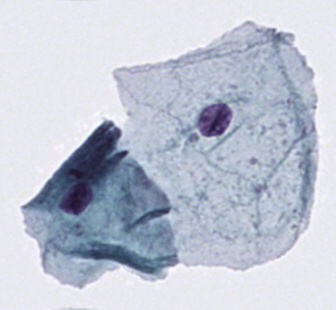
Urine cytology, liquid-based preparation, Papanicolaou stain.
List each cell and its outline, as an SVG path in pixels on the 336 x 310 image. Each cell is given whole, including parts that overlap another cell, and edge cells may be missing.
1. Superficial squamous cell: d="M291 33L246 21L228 34L218 37L207 47L194 49L172 61L120 67L115 71L114 80L128 115L124 125V147L134 165L124 206L128 234L132 239L149 236L159 230L183 264L216 265L240 271L278 258L298 241L310 223L314 203V185L318 172V134L314 114L318 98L314 88L313 71L301 52L294 47V36Z"
2. Superficial squamous cell: d="M113 119L101 123L21 208L27 235L38 243L46 275L74 289H80L113 273H135L153 283H162L180 268L185 259L172 203L157 190Z"
Cells identified: 2 superficial squamous cells.